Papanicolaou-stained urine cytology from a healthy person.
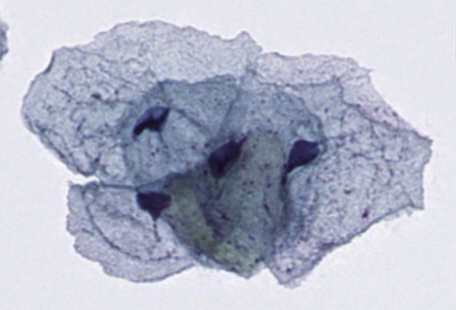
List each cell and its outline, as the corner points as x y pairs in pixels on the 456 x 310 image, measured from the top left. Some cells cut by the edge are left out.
- [60 47 26 91 21 110 23 124 67 168 81 177 94 177 111 187 138 187 161 192 170 204 172 228 178 241 196 255 202 242 206 201 210 190 237 165 249 143 251 127 261 113 260 84 256 77 256 64 262 54 261 48 248 33 241 33 234 39 222 39 196 28 178 27 162 21 122 23 96 36 86 45]: superficial squamous cell
- [257 68 240 81 216 79 203 85 172 85 163 89 158 100 133 120 124 142 124 153 128 158 130 175 137 185 136 192 139 198 161 214 175 240 190 253 195 263 204 269 222 269 245 278 253 277 268 267 276 255 302 232 306 221 306 203 318 187 320 170 328 149 328 135 324 125 305 95 292 87 265 80]: superficial squamous cell
- [264 53 247 78 241 80 223 102 218 127 207 143 201 162 188 171 165 178 165 181 170 185 174 196 170 217 174 229 201 266 226 269 243 277 254 275 259 269 267 267 280 284 296 289 325 256 345 246 375 223 398 219 424 207 422 172 430 161 432 142 415 131 377 94 368 71 350 58 335 55 287 57 279 53]: superficial squamous cell
- [215 173 208 165 202 164 181 171 169 171 151 181 140 183 110 183 100 179 90 183 72 184 68 191 66 227 68 233 74 237 75 250 85 258 96 261 106 275 138 283 160 281 186 271 199 261 216 233 208 209 210 196 216 185]: superficial squamous cell
In this view: 4 superficial squamous cells.